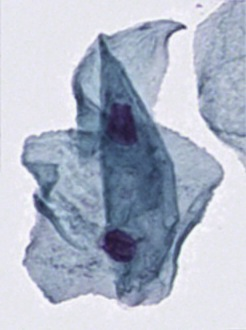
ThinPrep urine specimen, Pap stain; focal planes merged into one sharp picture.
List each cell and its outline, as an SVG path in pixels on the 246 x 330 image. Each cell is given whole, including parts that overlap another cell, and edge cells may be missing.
1. Superficial squamous epithelial cell: d="M169 19L141 23L115 35H99L71 77V90L77 106L75 125L85 139L95 144L101 158L107 219L110 224L125 229H151L169 220L175 211L173 165L164 147L163 130L153 121L151 107L157 99L169 64L167 42L172 33L181 27L177 21Z"
2. Superficial squamous epithelial cell: d="M218 160L181 134L160 127L131 139H120L87 129H60L29 136L23 145L21 165L37 183L33 194L37 221L31 229L29 244L23 255V267L51 303H63L67 299L83 295L108 297L124 307L161 303L169 297L175 283L179 251L185 238L203 218L211 197L223 180V168Z"
2 superficial squamous cells.